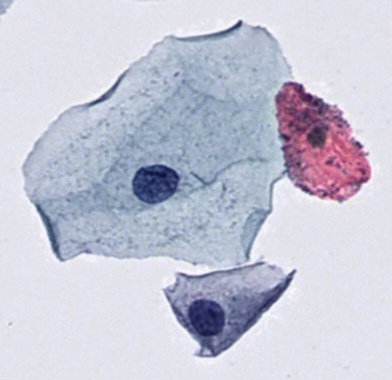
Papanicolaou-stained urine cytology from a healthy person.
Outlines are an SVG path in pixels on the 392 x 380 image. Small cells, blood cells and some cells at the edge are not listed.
1. Superficial squamous cell: d="M268 30L262 26H250L239 22L226 31L183 38L167 36L153 45L144 58L134 62L111 91L90 104L71 107L57 117L35 144L24 162L22 172L24 190L46 226L50 244L58 260H70L80 254H98L116 258L168 256L199 268H237L245 265L250 258L256 232L272 210V188L287 172L290 154L296 144L284 125L280 92L292 76V70L282 49Z"
2. Superficial squamous cell: d="M291 80L280 88L275 103L288 178L295 187L309 196L329 202H346L356 196L372 177V166L366 149L355 138L339 107L327 104Z"
3. Superficial squamous cell: d="M289 274L270 264H253L204 274H182L164 291L178 322L200 344L199 356L214 358L229 349L282 296L290 284Z"
In this view: 3 superficial squamous cells.